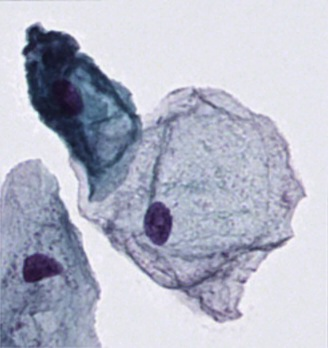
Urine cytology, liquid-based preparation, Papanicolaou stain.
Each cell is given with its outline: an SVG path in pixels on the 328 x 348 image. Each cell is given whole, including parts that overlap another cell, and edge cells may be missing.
- d="M31 22L27 26L26 45L21 48L25 66L24 79L31 104L42 124L58 136L76 163L84 169L90 201H102L125 183L141 148L142 119L135 107L133 90L109 77L100 68L94 56L81 52L76 38L60 30H45Z": superficial squamous epithelial cell
- d="M92 123L81 143L67 158L69 167L77 177L80 217L97 227L114 250L127 259L135 270L175 293L195 318L215 323L241 320L238 306L250 279L275 248L292 238L295 211L308 195L306 185L296 171L287 140L269 118L255 113L226 91L214 88L173 91L146 117L117 115Z": superficial squamous epithelial cell
Cells identified: 2 superficial squamous cells.